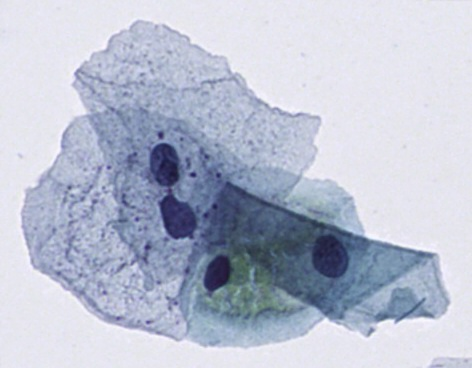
ThinPrep urine specimen, Pap stain; focal planes merged into one sharp picture.
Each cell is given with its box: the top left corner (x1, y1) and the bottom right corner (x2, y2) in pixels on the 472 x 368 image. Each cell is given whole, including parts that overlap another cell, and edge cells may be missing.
Superficial squamous cell at x1=73, y1=21, x2=320, y2=290
Superficial squamous cell at x1=23, y1=106, x2=251, y2=342
Superficial squamous cell at x1=180, y1=165, x2=370, y2=348
Superficial squamous cell at x1=203, y1=182, x2=451, y2=339
In this view: 4 superficial squamous cells.